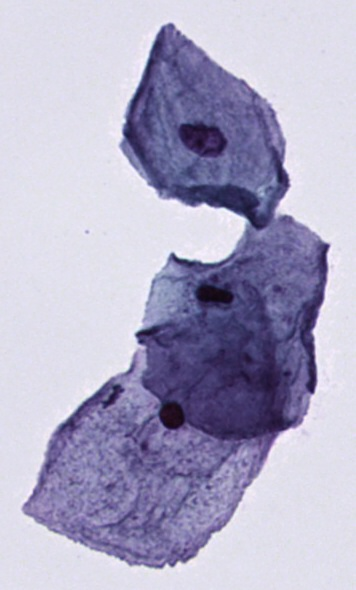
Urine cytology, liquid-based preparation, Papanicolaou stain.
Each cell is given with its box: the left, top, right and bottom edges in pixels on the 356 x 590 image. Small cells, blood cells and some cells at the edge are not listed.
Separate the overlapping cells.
3 superficial squamous cells.
Superficial squamous cell at left=120, top=23, right=290, bottom=227
Superficial squamous cell at left=136, top=215, right=328, bottom=439
Superficial squamous cell at left=22, top=315, right=280, bottom=569